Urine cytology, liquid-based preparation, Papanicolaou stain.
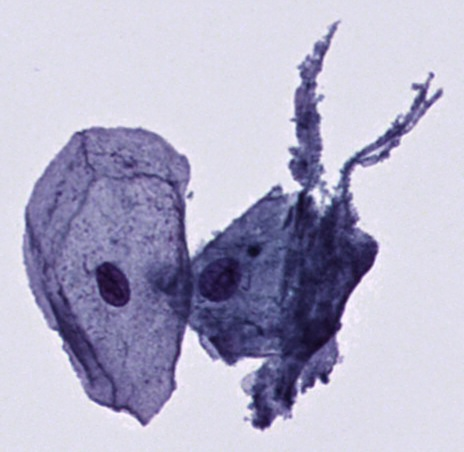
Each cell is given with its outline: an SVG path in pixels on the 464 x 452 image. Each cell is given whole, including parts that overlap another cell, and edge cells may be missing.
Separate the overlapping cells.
In this view: 2 superficial squamous cells.
- d="M99 126L76 132L35 183L26 207L22 258L36 304L48 326L61 335L65 352L86 394L110 410L132 414L141 423L148 424L159 413L176 387L174 372L182 348L185 321L192 305L194 282L184 228V190L190 178V166L180 152L154 132L144 128Z": superficial squamous epithelial cell
- d="M272 188L182 264L168 282V301L174 314L188 324L210 358L235 364L243 358H260L274 352L299 371L303 387L310 388L328 382L338 357L336 332L342 324L344 306L357 284L372 268L378 255V243L356 226V215L351 208H330L321 212L306 192H298L288 197L279 188Z": superficial squamous epithelial cell